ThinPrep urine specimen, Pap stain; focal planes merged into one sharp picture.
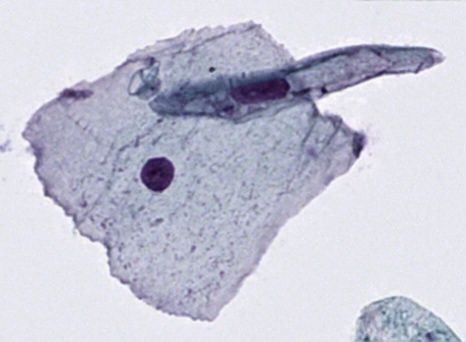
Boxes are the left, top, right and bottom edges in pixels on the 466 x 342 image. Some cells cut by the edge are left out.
Superficial squamous cells: left=151, top=44, right=442, bottom=122; left=23, top=21, right=367, bottom=321; left=353, top=297, right=457, bottom=341
In this view: 3 superficial squamous cells.